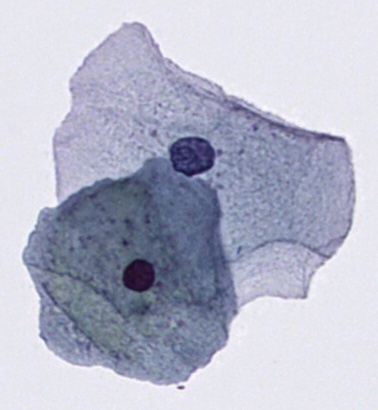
ThinPrep urine specimen, Pap stain; focal planes merged into one sharp picture.
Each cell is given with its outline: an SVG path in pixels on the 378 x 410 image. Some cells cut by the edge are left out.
- d="M115 29L94 49L71 79V108L56 135L54 160L56 178L57 174L59 177L58 250L67 268L81 277L96 281L126 307L149 314L197 312L226 321L259 300H304L319 269L342 246L350 230L352 171L347 140L340 136H329L306 125L285 123L231 98L219 86L208 83L192 71L174 66L158 48L155 34L146 23L130 22Z": superficial squamous epithelial cell
- d="M155 159L129 177L105 179L77 191L61 205L41 211L37 227L23 251V259L41 299L39 333L51 351L75 365H99L125 377L157 385H176L187 381L193 372L208 364L215 353L226 345L229 327L236 317L239 303L223 252L219 230L221 215L214 190L201 178L173 167L169 161Z": superficial squamous epithelial cell
Cells identified: 2 superficial squamous cells.